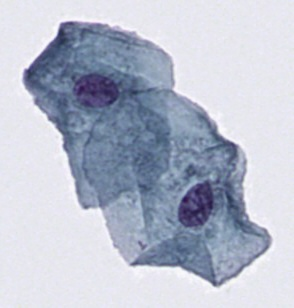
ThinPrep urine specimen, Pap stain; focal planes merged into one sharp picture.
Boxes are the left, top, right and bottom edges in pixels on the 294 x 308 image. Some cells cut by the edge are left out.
1. Superficial squamous cell: left=23, top=22, right=175, bottom=208
2. Superficial squamous cell: left=79, top=88, right=271, bottom=286
2 superficial squamous cells.